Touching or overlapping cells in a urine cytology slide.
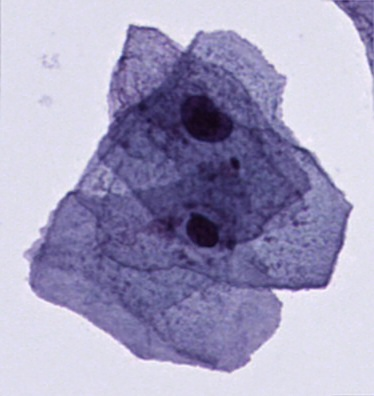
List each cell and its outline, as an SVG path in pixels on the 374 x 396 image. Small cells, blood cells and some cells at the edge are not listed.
- d="M129 24L122 55L107 89V127L101 154L112 171L136 191L166 237L188 256L204 259L227 251L244 241L239 244L243 245L261 231L279 223L291 211L302 207L308 193L299 160L248 85L239 77L216 69L201 60L181 35L162 27Z": superficial squamous epithelial cell
- d="M199 32L164 83L139 102L113 115L106 134L79 178L74 196L86 205L95 219L102 251L120 264L150 268L184 263L210 276L245 288L323 290L331 282L337 257L345 242L351 202L331 182L314 155L299 144L281 117V103L287 83L284 76L266 61L251 42L229 30Z": superficial squamous epithelial cell
- d="M281 322V303L273 293L264 268L243 248L253 227L245 203V189L238 180L224 174L188 176L171 184L151 186L138 192H108L92 196L73 190L65 195L51 212L47 224L25 255L30 264L29 285L39 298L77 312L143 360H164L208 370L234 372L249 362L254 351L275 334Z": superficial squamous epithelial cell
Cells identified: 3 superficial squamous cells.